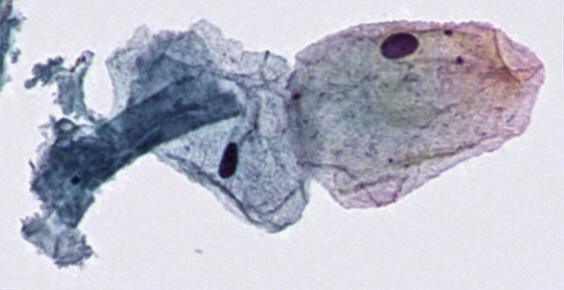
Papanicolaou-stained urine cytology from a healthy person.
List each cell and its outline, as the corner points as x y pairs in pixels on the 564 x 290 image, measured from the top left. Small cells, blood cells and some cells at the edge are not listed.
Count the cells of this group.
Cells identified: 2 superficial squamous cells.
Superficial squamous epithelial cell at [539 58 527 47 484 21 386 21 356 25 326 35 298 51 296 65 288 81 286 141 300 171 307 178 321 184 333 200 345 208 370 209 391 205 458 163 490 153 512 137 522 135 530 124 532 109 546 75]
Superficial squamous epithelial cell at [158 32 143 67 143 75 154 83 153 88 133 100 109 124 126 121 142 126 150 135 152 151 159 161 204 187 224 209 247 224 270 233 278 233 294 224 304 213 310 200 308 185 321 170 324 160 322 138 312 103 302 89 295 69 278 54 245 48 242 43 224 36 218 27 207 20 194 23 184 33]